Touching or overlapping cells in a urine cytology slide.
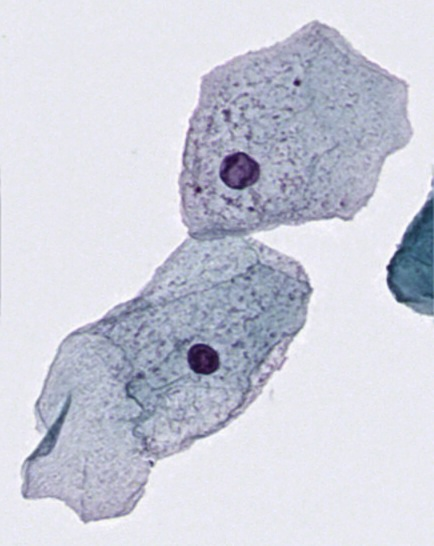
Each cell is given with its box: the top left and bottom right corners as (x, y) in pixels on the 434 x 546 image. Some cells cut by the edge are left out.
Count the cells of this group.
Cells identified: 2 superficial squamous cells.
- (179, 21), (413, 241): superficial squamous cell
- (21, 227), (311, 523): superficial squamous cell